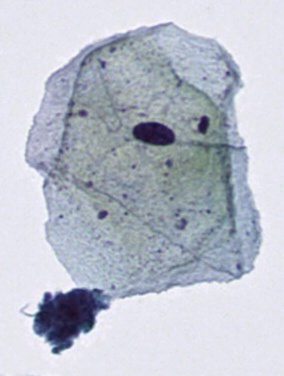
ThinPrep urine specimen, Pap stain; focal planes merged into one sharp picture.
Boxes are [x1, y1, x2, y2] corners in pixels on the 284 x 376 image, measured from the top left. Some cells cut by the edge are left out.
Superficial squamous cells: [24, 24, 262, 298]; [32, 288, 110, 354]
In this view: 2 superficial squamous cells.